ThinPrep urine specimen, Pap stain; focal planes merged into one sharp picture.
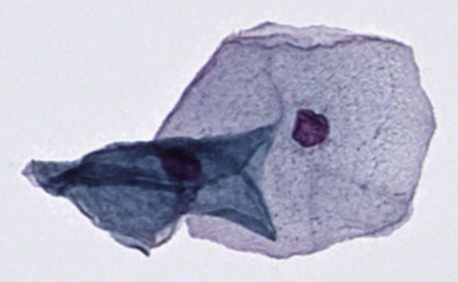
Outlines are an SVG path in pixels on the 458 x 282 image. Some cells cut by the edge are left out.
Superficial squamous cell at d="M222 40L213 57L189 83L178 104L166 117L155 143L169 174L185 195V205L189 211L187 233L191 237L213 241L233 251L288 259L296 255L316 253L339 241L387 236L409 221L413 215V198L419 185L423 163L437 126L433 107L421 89L419 70L409 45L387 37L357 35L333 27H290L273 21L237 31Z"
Superficial squamous cell at d="M283 119L262 128L228 136L187 137L134 144L114 143L78 161L32 160L27 162L24 174L35 185L43 187L53 196L67 197L75 202L95 227L109 229L122 247L136 249L147 256L152 255L154 247L172 239L182 227L184 215L190 213L220 217L276 242L278 231L267 206L265 177L270 148Z"
In this view: 2 superficial squamous cells.